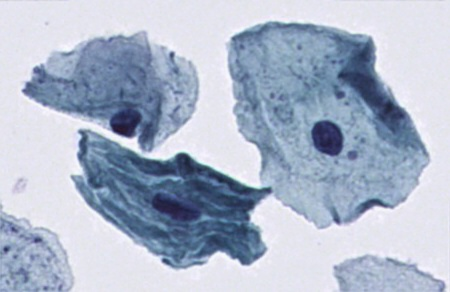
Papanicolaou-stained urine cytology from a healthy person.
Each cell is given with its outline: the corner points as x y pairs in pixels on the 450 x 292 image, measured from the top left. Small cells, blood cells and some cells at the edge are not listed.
- [199 83 197 73 189 61 165 46 152 45 145 33 137 32 127 36 91 38 68 52 53 53 46 63 34 70 23 88 23 94 43 107 105 125 117 136 135 138 137 146 143 151 153 152 191 117 197 102]: superficial squamous epithelial cell
- [235 34 227 45 231 88 235 98 233 112 241 134 259 147 259 177 273 195 321 230 332 224 354 222 371 208 393 208 408 197 429 164 429 153 409 114 395 102 392 92 375 68 375 42 371 36 351 34 339 28 318 24 263 23]: superficial squamous epithelial cell
- [82 132 77 150 81 172 73 178 77 190 102 217 162 259 169 268 180 270 201 266 217 252 228 254 249 266 267 251 261 230 251 222 253 208 269 195 267 188 251 188 201 165 187 154 180 154 170 160 146 160 92 130]: superficial squamous epithelial cell
In this view: 3 superficial squamous cells.